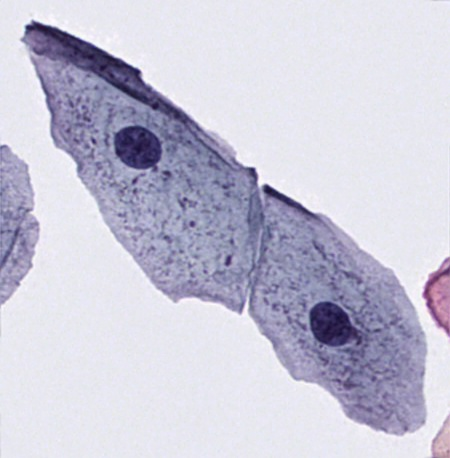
ThinPrep urine specimen, Pap stain; focal planes merged into one sharp picture.
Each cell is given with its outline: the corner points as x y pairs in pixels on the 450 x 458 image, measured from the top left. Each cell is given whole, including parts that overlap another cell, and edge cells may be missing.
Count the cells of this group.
Cells identified: 2 superficial squamous cells.
1. Superficial squamous cell: [29 24 23 40 51 111 51 138 61 151 74 159 81 183 95 197 105 223 115 239 137 261 151 283 170 300 195 297 225 305 227 309 237 313 243 311 253 291 265 239 265 218 257 191 255 169 242 165 231 145 197 124 185 111 151 89 144 82 140 72 129 64 59 28 38 23]
2. Superficial squamous cell: [261 186 255 197 253 209 257 257 251 274 251 291 247 311 254 323 270 340 276 356 289 375 297 381 317 383 329 391 351 420 389 435 407 435 421 429 427 421 427 404 423 391 427 342 417 313 393 271 358 248 351 237 332 220 305 209 269 185]